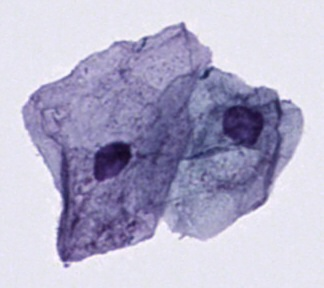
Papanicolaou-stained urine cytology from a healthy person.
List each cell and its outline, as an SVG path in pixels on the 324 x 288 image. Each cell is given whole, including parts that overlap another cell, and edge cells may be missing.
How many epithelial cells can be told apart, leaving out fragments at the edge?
Cells identified: 2 superficial squamous cells.
1. Superficial squamous cell: d="M184 24L167 26L136 42H114L101 52L82 60L66 78L39 88L22 109V120L38 154L50 168L56 187L64 198L56 236V252L61 260L68 264L88 256L144 242L154 235L162 220L168 201V190L194 132L190 100L202 76L212 66L211 52Z"
2. Superficial squamous cell: d="M216 68L181 76L164 88L152 112V118L137 140L133 166L135 182L146 205L163 218L174 233L200 240L210 239L268 200L278 174L294 156L304 131L303 114L297 105L280 98L271 88L250 86L234 74Z"